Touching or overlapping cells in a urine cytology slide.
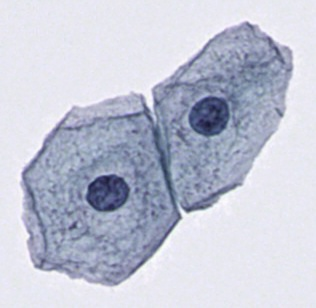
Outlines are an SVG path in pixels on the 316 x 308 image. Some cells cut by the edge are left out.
- d="M248 22L231 26L216 35L195 57L180 66L168 79L157 84L152 92L156 124L154 134L164 174L172 196L185 212H198L211 207L222 195L244 181L259 151L275 132L286 110V93L294 68V55L290 49L276 44L259 27Z": superficial squamous cell
- d="M142 95L128 94L108 98L91 106L73 107L50 130L40 152L24 169L21 181L24 194L22 218L28 232V252L32 264L39 270H56L71 278H82L93 284L116 286L131 277L162 246L180 220L166 169V141Z": superficial squamous cell
In this view: 2 superficial squamous cells.